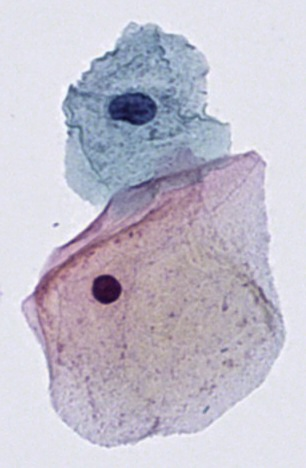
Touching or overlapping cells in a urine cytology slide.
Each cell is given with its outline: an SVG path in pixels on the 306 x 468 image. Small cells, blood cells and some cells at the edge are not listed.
1. Superficial squamous cell: d="M153 22H131L125 26L113 50L91 62L88 71L70 88L63 104V116L67 124L65 180L73 192L101 209L105 217L120 224L138 217L164 190L184 188L197 183L230 155L229 124L207 116L205 113L209 72L205 57L184 37L164 32Z"
2. Superficial squamous cell: d="M257 152L223 154L210 160L183 158L157 177L121 187L107 200L102 213L73 240L53 250L45 262L39 283L22 302L21 310L47 358L51 379V406L61 420L91 443L98 446H124L149 436L201 431L257 388L279 356L285 342V325L267 260L269 226L263 192L265 163Z"
In this view: 2 superficial squamous cells.